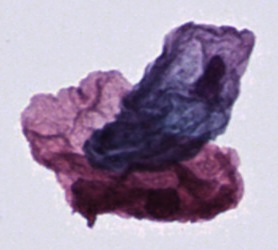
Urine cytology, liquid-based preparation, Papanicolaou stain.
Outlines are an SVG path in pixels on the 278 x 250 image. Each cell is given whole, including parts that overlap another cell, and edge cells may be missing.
1. Superficial squamous epithelial cell: d="M253 31H241L229 25L187 23L167 33L163 42V53L147 66L138 87L125 95L119 116L87 142L85 157L90 165L110 175L128 171L154 173L187 161L220 136L228 125L233 102L239 94V82L255 45Z"
2. Superficial squamous epithelial cell: d="M22 112V128L34 162L58 177L59 188L64 192L71 214L74 217L82 216L89 231L95 228L101 213L120 215L126 220L148 219L161 224L174 221H208L221 211L237 208L243 197L244 176L239 170L238 150L214 145L187 133L174 134L165 127L166 115L172 104L168 98L156 91L138 89L122 77L118 69L92 71L78 85L62 87L54 96L36 94L31 99L30 108Z"
In this view: 2 superficial squamous cells.